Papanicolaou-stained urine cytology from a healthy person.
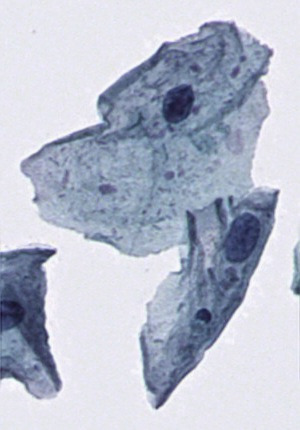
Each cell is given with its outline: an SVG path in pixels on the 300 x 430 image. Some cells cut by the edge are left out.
Superficial squamous cell at d="M271 48L257 42L250 33L238 29L231 21H210L194 34L164 44L150 59L118 79L99 96L96 107L102 120L100 124L82 128L54 140L20 163V170L34 184V205L41 217L48 224L82 233L88 239L107 243L124 255L145 257L169 247L191 243L204 230L222 224L236 204L252 189V163L260 127L268 115V92L262 79L270 64Z"
Superficial squamous cell at d="M273 187H258L240 199H220L191 215L188 221V238L182 245L184 265L166 277L147 305L146 322L140 333L148 403L154 408L162 407L177 384L197 366L244 300L250 279L272 233L274 208L278 199V192Z"
In this view: 2 superficial squamous cells.